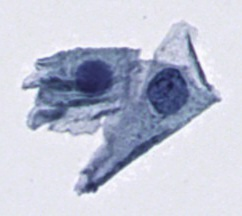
Touching or overlapping cells in a urine cytology slide.
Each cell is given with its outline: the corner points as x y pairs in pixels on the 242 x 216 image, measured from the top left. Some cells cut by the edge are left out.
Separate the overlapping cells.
2 superficial squamous cells.
Superficial squamous epithelial cell at [140 54 135 48 77 48 40 59 35 64 34 73 23 82 25 90 37 92 35 106 27 118 28 126 31 130 50 128 67 134 99 132 104 119 122 106 137 89 143 66]
Superficial squamous epithelial cell at [186 22 173 25 152 58 140 61 127 74 123 84 123 97 120 104 104 120 103 142 82 170 75 185 77 193 91 194 97 191 123 166 218 103 221 98 219 91 205 78 195 54 196 32]